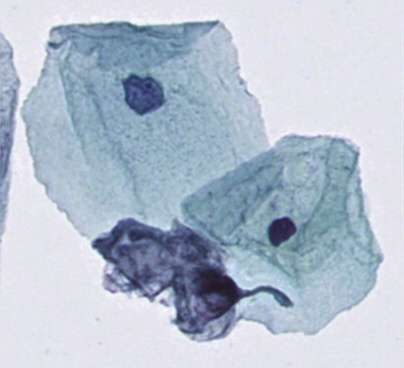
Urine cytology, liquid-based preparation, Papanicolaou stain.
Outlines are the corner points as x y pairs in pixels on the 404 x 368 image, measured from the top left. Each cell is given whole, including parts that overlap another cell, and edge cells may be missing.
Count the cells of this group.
In this view: 2 superficial squamous cells.
- [223 23 208 20 137 26 128 22 96 22 55 26 50 30 40 80 22 107 22 118 34 160 36 179 46 188 50 200 66 214 80 234 90 238 98 237 129 218 160 228 171 226 179 219 208 240 222 242 272 192 282 176 282 160 270 148 258 100 243 82 232 36]: superficial squamous epithelial cell
- [292 134 278 140 270 150 208 183 187 197 180 210 180 222 184 228 208 240 220 251 224 268 238 288 238 315 242 320 260 322 273 334 298 332 312 335 323 329 337 314 362 302 374 288 382 253 368 221 360 184 360 152 352 140 337 136]: superficial squamous epithelial cell